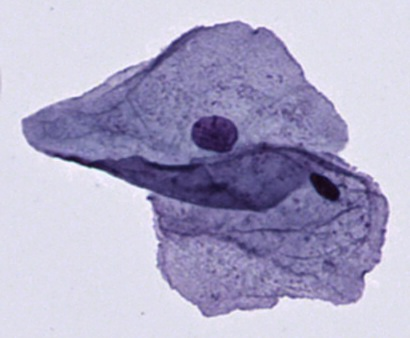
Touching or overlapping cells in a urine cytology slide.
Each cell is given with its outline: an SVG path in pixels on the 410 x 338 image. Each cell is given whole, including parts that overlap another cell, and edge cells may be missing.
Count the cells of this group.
In this view: 2 superficial squamous cells.
- d="M348 131L330 100L309 83L301 65L294 60L281 39L264 27L255 29L243 21L193 27L157 58L125 68L83 97L53 103L23 119L21 125L26 140L37 151L50 157L107 171L123 181L158 195L207 207L251 213L267 211L297 191L319 162L343 151L347 144Z": superficial squamous cell
- d="M164 172V185L156 189L151 197L153 227L159 241L156 255L158 271L175 291L197 305L202 314L218 317L234 309H271L283 297L322 299L335 305H351L363 297L364 275L383 257L385 227L389 218V201L367 173L360 172L339 157L319 155L291 145H246L229 155L179 169H167Z": superficial squamous cell